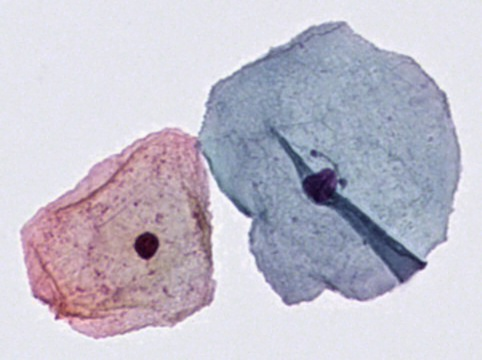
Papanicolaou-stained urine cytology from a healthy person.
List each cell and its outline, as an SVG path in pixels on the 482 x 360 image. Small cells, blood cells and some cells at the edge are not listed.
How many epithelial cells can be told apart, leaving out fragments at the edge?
In this view: 2 superficial squamous cells.
- d="M341 20L311 26L287 43L269 50L263 58L219 80L207 98L205 116L199 130V146L219 190L253 220L249 232V248L258 268L273 290L291 306L311 301L323 290H333L345 298L367 302L419 274L426 266L432 249L444 243L447 238L449 214L453 209V197L461 176V150L449 102L433 78L413 58L375 47Z": superficial squamous cell
- d="M185 130L165 128L131 142L125 150L97 163L69 191L36 211L21 228L19 237L31 294L50 309L57 319L84 336L110 338L144 328L171 327L197 310L209 306L215 298L217 288L213 277L211 184L199 143Z": superficial squamous cell